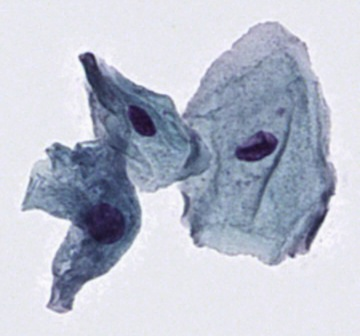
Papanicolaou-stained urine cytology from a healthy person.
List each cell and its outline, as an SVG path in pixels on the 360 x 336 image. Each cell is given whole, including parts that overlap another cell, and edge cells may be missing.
- d="M81 53L80 61L85 68L94 138L130 183L141 192H156L205 170L209 162L206 146L202 138L185 124L172 98L137 86L104 64L92 52Z": superficial squamous cell
- d="M264 22L249 29L210 66L201 86L184 110L182 130L186 138V158L180 190L184 198L182 224L196 245L201 248H213L229 256H256L270 266H278L288 258L303 256L309 251L328 212L338 176L330 160L332 115L324 100L320 82L311 69L308 50L301 40L282 25Z": superficial squamous cell
- d="M112 142L88 140L72 148L56 142L47 148L46 156L30 170L22 208L46 211L56 218L70 220V230L52 262L54 286L48 306L51 311L58 314H66L72 310L78 290L111 269L125 255L142 228V208L138 192L127 175L125 153Z": superficial squamous cell
Cells identified: 3 superficial squamous cells.